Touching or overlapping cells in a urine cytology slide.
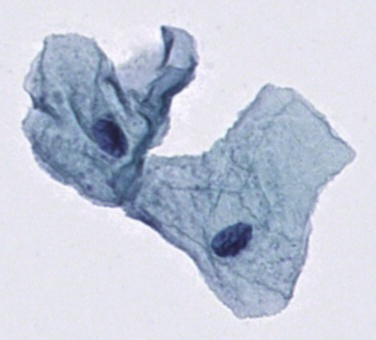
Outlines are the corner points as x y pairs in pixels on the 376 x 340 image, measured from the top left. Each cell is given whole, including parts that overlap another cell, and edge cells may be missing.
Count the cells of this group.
Cells identified: 2 superficial squamous cells.
Superficial squamous epithelial cell at [184 30 173 26 164 27 160 32 162 40 160 44 140 49 119 68 86 36 49 35 24 80 24 87 32 98 32 109 22 123 22 130 30 140 32 154 42 170 58 182 74 188 92 204 122 206 134 197 144 178 146 154 160 144 170 128 172 100 189 85 198 66 194 40]
Superficial squamous epithelial cell at [270 84 262 88 251 105 243 110 229 133 201 156 143 156 123 169 118 180 120 204 126 214 158 232 174 247 184 250 197 264 208 288 239 318 270 318 281 313 290 304 297 278 308 257 312 214 319 194 336 174 356 158 352 146 337 135 329 121 307 99 291 88]